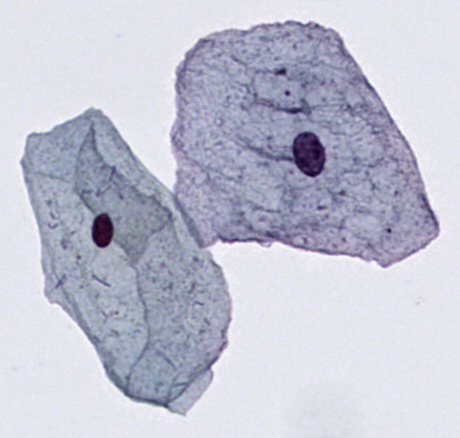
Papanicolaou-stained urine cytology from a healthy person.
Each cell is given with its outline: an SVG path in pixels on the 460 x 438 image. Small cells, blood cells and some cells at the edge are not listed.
- d="M203 36L189 50L176 70V121L170 129V148L176 162L174 198L198 244L208 248L220 241H253L262 245L283 243L316 253L351 255L390 267L422 250L437 237L440 225L430 207L411 147L345 48L339 34L317 23L285 21L264 23L243 31L224 29Z": superficial squamous epithelial cell
- d="M31 133L26 137L22 173L40 229L44 293L47 299L60 306L78 323L95 347L106 377L128 399L162 407L179 415L188 413L212 383V366L226 351L228 327L232 318V301L222 267L211 255L210 243L204 239L196 223L180 209L173 192L134 155L114 123L101 110L88 109L50 131Z": superficial squamous epithelial cell
2 superficial squamous cells.